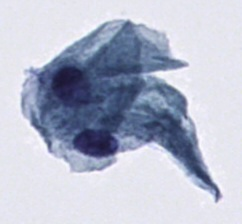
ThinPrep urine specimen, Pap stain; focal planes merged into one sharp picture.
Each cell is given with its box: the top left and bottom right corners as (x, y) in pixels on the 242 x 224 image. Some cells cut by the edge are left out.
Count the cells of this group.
In this view: 2 superficial squamous cells.
1. Superficial squamous epithelial cell: (36, 20), (188, 152)
2. Superficial squamous epithelial cell: (21, 60), (223, 205)